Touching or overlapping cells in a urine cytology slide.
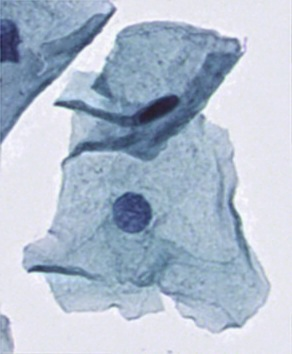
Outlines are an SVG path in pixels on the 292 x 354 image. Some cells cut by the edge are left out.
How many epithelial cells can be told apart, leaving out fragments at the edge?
In this view: 2 superficial squamous cells.
1. Superficial squamous epithelial cell: d="M244 43L236 37H224L211 29H199L176 21L136 23L120 30L116 34L102 72L96 75L76 71L69 79L66 91L57 100L59 106L68 109L72 114L71 152L109 151L130 155L142 161L154 159L168 139L201 114L230 69L244 54Z"
2. Superficial squamous epithelial cell: d="M222 127L198 111L174 109L161 115H102L88 111L77 112L74 123L85 129V135L81 139L71 141L70 153L60 163L62 183L52 227L44 239L35 241L24 249L22 267L30 273L44 274L59 305L66 311L117 309L128 321H134L142 315L156 313L165 308L164 299L168 297L175 302L184 319L207 331L222 333L242 327L265 304L270 295V285L259 260L244 237L241 217L234 207V195L238 186L234 148Z"